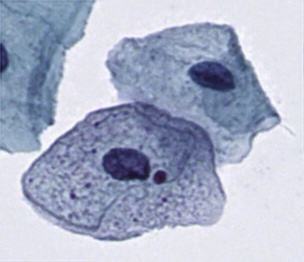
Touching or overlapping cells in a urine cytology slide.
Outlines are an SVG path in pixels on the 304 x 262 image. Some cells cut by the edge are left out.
Superficial squamous epithelial cell at d="M229 25L190 23L144 37H125L117 42L106 59L108 73L119 97L136 111L141 124L155 137L164 163L173 171L192 173L214 165H234L248 155L254 135L280 125L281 115L267 98L256 72L242 52L237 33Z"
Superficial squamous epithelial cell at d="M22 177L24 197L42 219L64 230L104 241H123L164 227L213 225L220 219L226 205V193L216 175L214 151L205 131L148 103H121L88 114L55 140L24 171Z"
Cells identified: 2 superficial squamous cells.